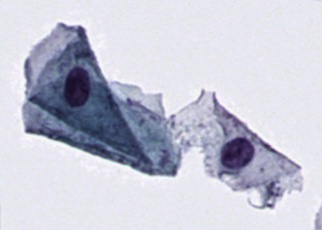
ThinPrep urine specimen, Pap stain; focal planes merged into one sharp picture.
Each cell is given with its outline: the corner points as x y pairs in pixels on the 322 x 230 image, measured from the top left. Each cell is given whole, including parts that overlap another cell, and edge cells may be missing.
Superficial squamous cell at [29 55 27 99 22 111 25 131 29 135 41 135 79 147 142 173 175 177 181 167 183 153 175 143 165 118 162 97 155 93 150 95 137 85 109 82 99 68 86 31 77 25 62 23]
Superficial squamous cell at [169 118 169 131 185 153 197 156 204 175 232 191 251 193 256 208 275 209 287 194 303 191 303 169 298 162 267 145 241 117 220 104 212 92 203 92 191 105]
2 superficial squamous cells.